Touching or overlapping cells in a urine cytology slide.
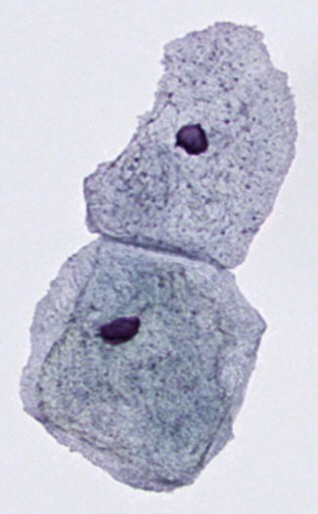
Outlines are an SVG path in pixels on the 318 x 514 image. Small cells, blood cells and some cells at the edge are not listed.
Superficial squamous cell at d="M220 21L165 45V69L157 87L155 103L137 119L135 137L127 149L116 160L100 164L83 181L85 225L91 233L130 243L141 249L203 259L217 266L233 269L247 257L253 237L271 214L279 188L293 163L297 125L295 101L289 89L287 75L273 68L261 31L248 25Z"
Superficial squamous cell at d="M104 235L66 260L48 292L35 307L29 331L31 355L21 372L19 394L25 413L42 424L63 446L85 456L93 465L101 467L120 483L142 491L168 493L192 484L204 466L233 439V422L247 393L248 381L257 358V347L267 325L264 318L245 299L231 271L211 257L159 249L143 241Z"
In this view: 2 superficial squamous cells.